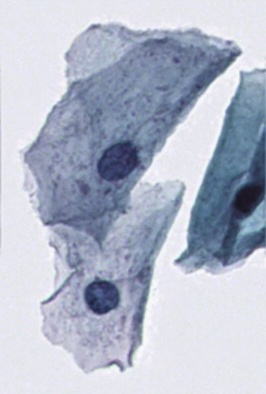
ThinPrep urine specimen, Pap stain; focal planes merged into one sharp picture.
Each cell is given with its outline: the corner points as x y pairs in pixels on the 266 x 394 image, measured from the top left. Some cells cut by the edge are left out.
Superficial squamous cell at [236 44 209 37 195 27 137 31 121 23 98 23 82 32 71 43 65 56 68 89 61 101 51 109 45 125 23 155 23 163 33 177 35 207 42 222 48 227 79 227 101 237 125 211 133 189 143 179 148 165 163 149 169 136 189 115 211 82 238 57 241 50]
Superficial squamous cell at [262 70 251 69 241 73 239 87 225 113 221 135 191 212 187 230 187 249 177 261 177 267 185 273 205 271 216 275 235 269 265 244 265 75]
Superficial squamous cell at [177 179 161 183 142 181 130 188 102 179 79 183 61 196 53 217 46 222 49 226 49 245 55 253 58 283 56 290 41 305 41 329 51 343 69 351 83 371 95 371 104 367 127 371 133 367 135 353 143 341 145 307 155 263 181 209 187 190 184 183]
3 superficial squamous cells.